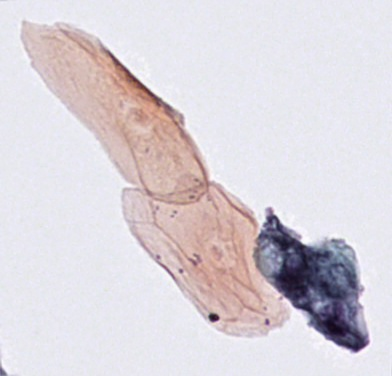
Touching or overlapping cells in a urine cytology slide.
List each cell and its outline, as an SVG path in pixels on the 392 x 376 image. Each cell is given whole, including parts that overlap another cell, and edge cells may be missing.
Superficial squamous cell at d="M22 24V44L31 64L49 91L98 138L129 185L148 197L176 206H189L204 196L210 184L208 169L196 143L186 132L184 118L178 110L156 96L94 35L86 34L64 22L49 25L32 22Z"
Superficial squamous cell at d="M121 192L122 214L129 231L150 258L172 277L176 286L208 324L226 336L235 338H262L283 327L290 316V310L274 287L280 271V256L265 236L256 214L249 205L229 193L224 186L201 174L174 178L152 190L128 186Z"
Superficial squamous cell at d="M267 211L256 249V263L264 278L296 310L305 313L310 327L350 352H362L370 344V334L364 310L360 305L364 287L356 255L351 246L340 238H326L314 244H304L296 231L285 226L272 210Z"
3 superficial squamous cells.